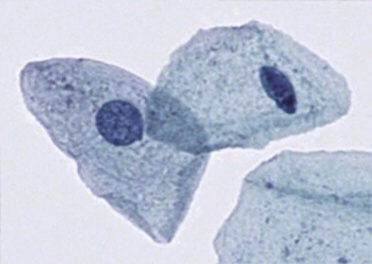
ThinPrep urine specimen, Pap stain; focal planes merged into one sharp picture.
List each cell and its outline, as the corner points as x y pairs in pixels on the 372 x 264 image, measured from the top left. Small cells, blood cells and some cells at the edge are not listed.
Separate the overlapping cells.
Cells identified: 2 superficial squamous cells.
1. Superficial squamous cell: [350 91 346 80 314 52 306 50 290 36 257 20 250 20 242 26 220 26 200 30 190 41 176 49 146 100 144 126 151 139 183 152 206 154 224 148 262 148 280 138 300 136 342 118 350 108]
2. Superficial squamous cell: [26 64 20 73 20 87 25 106 48 130 60 150 75 160 85 184 153 241 168 244 184 220 208 164 210 139 198 116 173 94 162 88 152 87 134 73 118 66 96 62 90 58 50 58]